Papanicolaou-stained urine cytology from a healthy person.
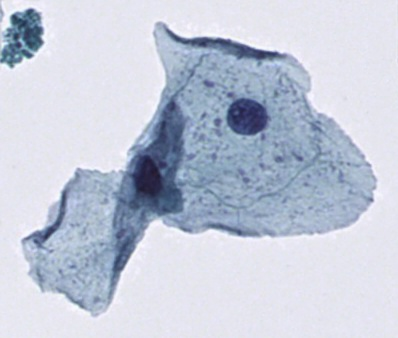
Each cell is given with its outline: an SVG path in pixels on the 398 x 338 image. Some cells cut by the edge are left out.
Superficial squamous cell at d="M153 33L167 81L158 111L147 127L144 152L161 177V183L153 196L157 217L169 226L189 233L217 229L238 237H292L326 233L348 227L365 211L373 199L377 183L375 174L356 144L341 127L311 107L307 97L311 79L296 58L286 53L247 47L229 39H185L164 23L159 22Z"
Superficial squamous cell at d="M176 99L169 101L154 125L143 132L126 162L123 184L114 209L111 235L112 269L119 280H122L128 259L146 231L154 222L179 213L187 204L183 185L187 126Z"
2 superficial squamous cells.